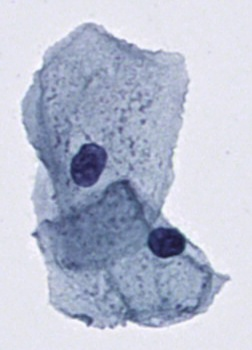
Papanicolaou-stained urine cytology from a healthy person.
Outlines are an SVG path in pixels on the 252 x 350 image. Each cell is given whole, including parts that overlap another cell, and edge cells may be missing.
- d="M96 23H85L49 48L43 65L35 73L32 85L22 99L24 129L40 161L32 189V205L38 218V245L49 266L86 271L103 269L144 245L174 180L172 156L182 127L184 97L188 89L186 63L180 54L140 49L118 37H112Z": superficial squamous cell
- d="M36 227V239L48 266V297L52 306L67 317L95 329H116L125 323L162 329L190 320L212 305L216 293L230 278L227 273L216 271L199 246L162 220L158 214V207L146 200L133 184L126 181L110 186L94 201L50 221H43Z": superficial squamous cell
In this view: 2 superficial squamous cells.